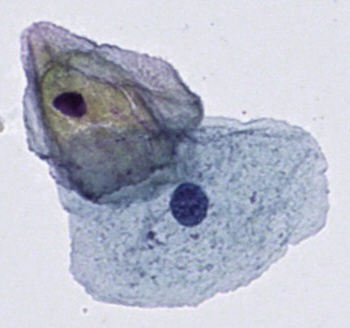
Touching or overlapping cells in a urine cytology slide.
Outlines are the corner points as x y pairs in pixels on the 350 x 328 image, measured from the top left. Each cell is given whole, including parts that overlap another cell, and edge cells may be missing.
Superficial squamous epithelial cell at [27 27 21 35 21 62 29 83 23 97 23 124 27 133 27 145 32 153 41 156 48 164 51 176 59 187 73 191 89 201 111 206 124 206 129 202 143 200 167 188 175 178 180 146 203 120 201 100 183 84 170 63 113 44 98 46 86 37 71 33 54 23 36 22]
Superficial squamous epithelial cell at [315 138 299 127 275 118 259 118 241 124 224 116 208 116 193 127 183 130 159 124 143 124 129 130 87 130 67 144 57 178 59 200 69 216 72 276 90 295 103 303 140 308 196 306 211 296 251 283 277 262 290 246 317 233 327 222 327 160]
2 superficial squamous cells.